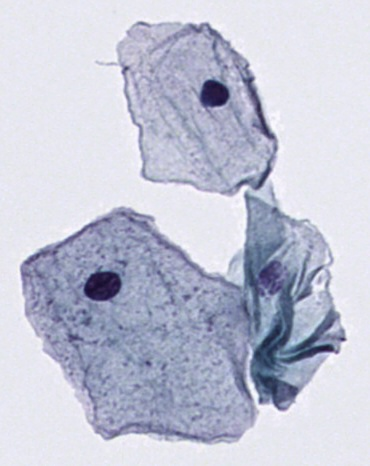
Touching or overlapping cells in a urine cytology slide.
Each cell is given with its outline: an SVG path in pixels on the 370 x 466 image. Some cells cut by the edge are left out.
Superficial squamous cell at d="M132 25L125 39L117 46V57L123 70V91L129 115L139 129L143 177L155 183H187L203 191L223 195H236L241 189L264 184L275 164L279 141L268 125L249 61L238 54L208 23L169 21L155 25L143 22Z"
Superficial squamous cell at d="M261 180L248 185L245 192L247 228L237 273L247 302L249 336L253 341L251 376L257 395L278 410L287 411L300 390L309 383L326 359L342 349L347 336L341 315L329 293V269L333 255L325 237L311 221L293 219L283 213L277 206L271 185Z"
Superficial squamous cell at d="M26 258L21 265V283L29 323L41 337L44 352L63 369L64 377L83 405L89 425L101 437L111 439L128 433H139L165 441H193L214 445L240 440L254 424L259 414L247 383L249 353L255 336V313L251 299L239 284L217 273H211L194 262L179 245H175L158 230L153 217L128 207H117L91 221L75 235L39 249Z"
In this view: 3 superficial squamous cells.